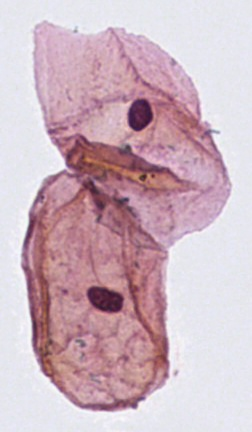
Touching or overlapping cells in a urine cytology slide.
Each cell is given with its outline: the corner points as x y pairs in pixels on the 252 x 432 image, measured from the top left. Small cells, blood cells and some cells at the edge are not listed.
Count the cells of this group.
2 superficial squamous cells.
Superficial squamous epithelial cell at [38 23 34 30 32 62 36 96 47 136 62 154 66 166 93 185 104 210 111 215 119 231 138 244 170 248 184 235 212 224 225 206 232 184 223 156 214 142 212 128 202 120 200 96 194 82 179 63 150 39 121 28 107 28 97 34 82 34 58 27 51 22]
Superficial squamous epithelial cell at [86 144 77 160 43 179 30 207 28 232 22 246 21 261 28 286 32 350 42 374 73 405 83 410 122 412 136 407 147 399 152 392 163 387 170 376 170 344 166 325 168 249 145 229 132 200 144 193 143 185 125 172 99 167 98 160 110 154 111 150 105 146]